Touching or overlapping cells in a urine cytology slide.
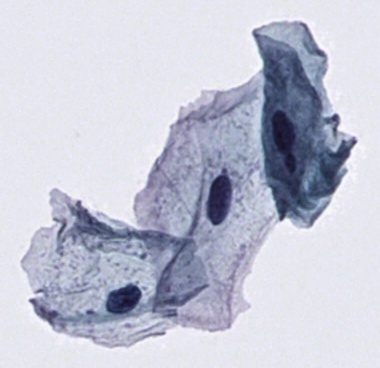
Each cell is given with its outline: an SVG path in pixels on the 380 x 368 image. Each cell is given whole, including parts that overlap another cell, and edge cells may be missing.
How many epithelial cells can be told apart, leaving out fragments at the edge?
In this view: 3 superficial squamous cells.
- d="M274 22L252 30V38L262 58L260 78L264 104L260 115V142L264 156V178L283 218H288L298 228H310L327 208L332 194L348 171L346 161L357 138L342 133L338 129L340 117L330 106L324 88L328 58L326 52L314 40L310 28L298 20Z": superficial squamous epithelial cell
- d="M263 71L244 85L231 90H206L194 102L182 106L178 118L168 131L166 146L151 168L146 186L134 198L132 212L140 228L138 232L149 249L162 258L156 298L165 310L177 315L180 324L190 328L219 332L227 329L235 317L247 310V300L242 293L245 278L270 230L287 216L292 202V189L272 165V89Z": superficial squamous epithelial cell
- d="M52 190V222L33 234L32 242L22 260V268L28 275L32 290L30 306L34 312L59 333L89 339L106 348H125L142 340L160 338L174 327L182 325L183 310L194 298L210 288L207 273L192 247L166 232L137 230L104 214L90 212L62 190Z": superficial squamous epithelial cell